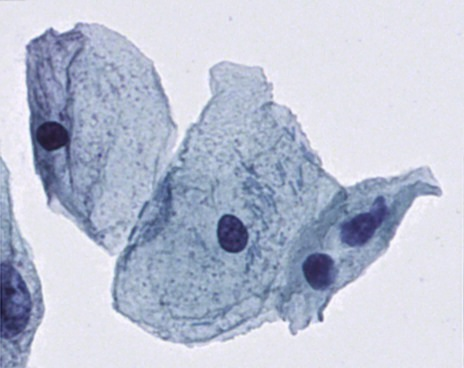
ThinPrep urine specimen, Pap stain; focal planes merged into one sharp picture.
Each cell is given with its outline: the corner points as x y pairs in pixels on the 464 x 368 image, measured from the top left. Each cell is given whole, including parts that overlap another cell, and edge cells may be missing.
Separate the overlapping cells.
4 superficial squamous cells.
1. Superficial squamous epithelial cell: [49 29 28 42 26 48 26 91 34 168 42 180 51 210 70 218 108 254 120 254 128 246 142 244 154 238 170 219 174 207 172 173 178 128 170 113 168 98 162 90 160 76 149 59 124 37 98 24 86 22 76 24 72 30 62 34]
2. Superficial squamous epithelial cell: [258 66 220 62 212 67 210 102 204 106 200 118 187 131 180 148 174 152 154 193 140 212 136 230 116 258 112 280 112 304 115 311 150 335 166 342 198 348 211 342 222 342 242 336 266 322 286 320 292 297 305 282 304 270 307 264 317 259 328 262 326 243 330 232 343 216 346 192 337 179 322 168 319 156 308 142 294 114 274 100 274 90]
3. Superficial squamous epithelial cell: [430 167 354 184 333 197 321 209 315 229 318 240 332 263 339 290 350 283 356 284 381 261 415 200 441 198 446 195 442 183]
4. Superficial squamous epithelial cell: [340 218 321 215 304 220 283 265 283 285 277 301 277 313 286 333 293 339 299 338 314 322 324 318 331 305 360 273 364 259 364 243]